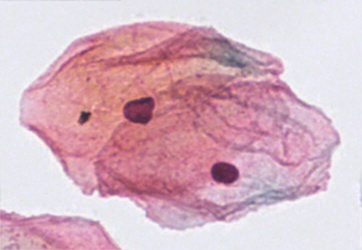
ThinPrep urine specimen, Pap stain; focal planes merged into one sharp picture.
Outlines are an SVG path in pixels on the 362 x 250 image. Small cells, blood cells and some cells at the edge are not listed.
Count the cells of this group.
Cells identified: 2 superficial squamous cells.
Superficial squamous epithelial cell at d="M283 61L275 55L232 41L209 25L195 27L177 21H141L111 27L75 39L25 89L19 108V121L27 131L34 133L59 160L67 177L85 194L128 197L136 202L171 199L210 186L227 165L277 135L285 123L289 104L295 97L281 77L284 71Z"
Superficial squamous epithelial cell at d="M97 163V189L103 197H129L153 223L175 231H188L209 223H235L263 207L323 192L329 187L331 156L340 139L329 117L322 110L296 96L282 79L221 81L210 77H190L167 86L149 99L135 102L127 119L110 137Z"